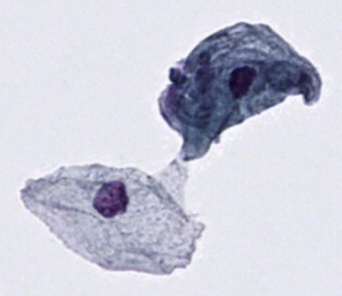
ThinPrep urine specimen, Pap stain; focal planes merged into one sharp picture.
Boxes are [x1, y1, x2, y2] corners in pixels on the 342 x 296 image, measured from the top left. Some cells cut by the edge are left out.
Superficial squamous cells: [157, 22, 321, 162]; [21, 160, 205, 276]
Cells identified: 2 superficial squamous cells.